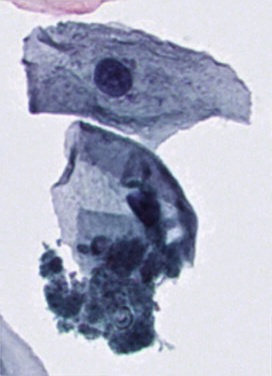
Papanicolaou-stained urine cytology from a healthy person.
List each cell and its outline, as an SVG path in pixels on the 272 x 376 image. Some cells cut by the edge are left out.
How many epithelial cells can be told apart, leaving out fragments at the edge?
3 superficial squamous cells.
1. Superficial squamous cell: d="M26 36L22 65L26 72V100L29 110L34 114H62L94 120L106 128L136 137L149 149L160 146L178 130H184L196 122L223 118L247 124L252 116L251 94L240 76L228 64L203 51L190 50L160 40L152 34L120 22H62L55 26L34 28Z"
2. Superficial squamous cell: d="M72 122L64 138V150L68 158L66 168L50 190L62 240L69 245L75 261L83 271L91 276H100L123 284L134 299L144 300L151 296L158 283L178 278L194 261L198 218L166 164L136 140L118 136L103 128L84 122Z"
3. Superficial squamous cell: d="M80 207L74 254L78 272L91 284L118 291L128 297L137 290L141 280L137 263L138 238L135 223L125 217L104 218Z"